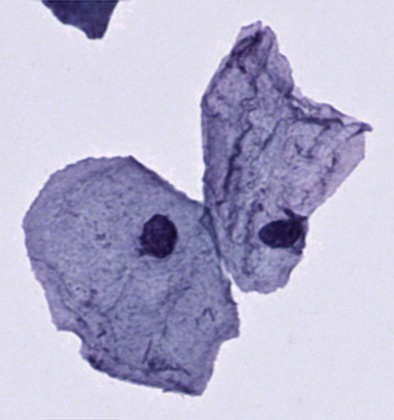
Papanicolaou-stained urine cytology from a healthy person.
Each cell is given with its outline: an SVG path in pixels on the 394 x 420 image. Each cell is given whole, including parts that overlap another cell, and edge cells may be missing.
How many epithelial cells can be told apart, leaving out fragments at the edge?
In this view: 2 superficial squamous cells.
1. Superficial squamous cell: d="M256 22L240 29L232 51L222 60L201 98V144L205 164L203 199L207 225L217 244L219 258L235 282L245 290L272 292L287 282L290 272L300 259L310 216L365 156V139L371 126L342 114L329 104L314 102L300 93L293 80L289 62L278 50L275 32Z"
2. Superficial squamous cell: d="M55 172L23 219L25 249L29 254L34 276L47 296L54 324L59 330L72 332L80 337L82 358L91 368L111 378L186 396H201L211 380L219 347L225 340L235 338L239 334V312L233 300L231 280L221 264L219 238L210 212L197 200L188 197L131 156L86 158Z"